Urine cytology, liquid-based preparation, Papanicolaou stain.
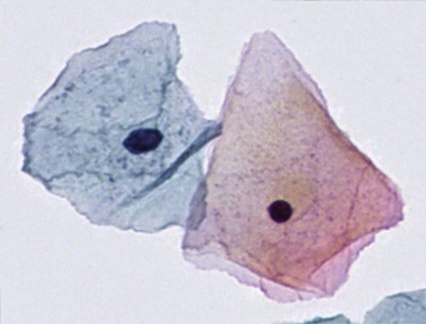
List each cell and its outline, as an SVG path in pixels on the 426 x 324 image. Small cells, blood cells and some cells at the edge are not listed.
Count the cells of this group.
In this view: 2 superficial squamous cells.
Superficial squamous cell at d="M167 22L144 23L131 32L112 37L97 48L83 50L71 57L53 86L43 94L35 111L27 114L23 120L24 173L39 180L51 193L67 198L79 214L94 224L137 232H159L168 226L193 227L205 216L203 150L221 128L202 114L188 88L177 78V66L181 58L179 34L176 28Z"
Superficial squamous cell at d="M263 30L253 34L243 48L236 75L227 88L219 119L213 124L209 168L191 199L185 218L181 251L186 261L195 268L219 270L243 286L261 288L270 298L286 297L302 302L324 300L341 288L349 276L354 260L369 246L375 235L402 221L405 212L403 197L396 183L337 128L329 116L327 102L319 86L299 66L290 51L273 32Z"